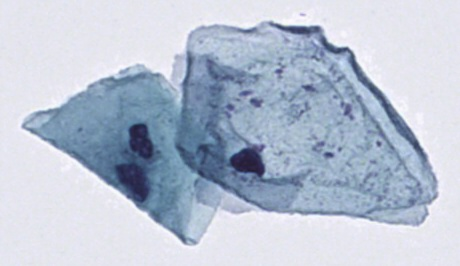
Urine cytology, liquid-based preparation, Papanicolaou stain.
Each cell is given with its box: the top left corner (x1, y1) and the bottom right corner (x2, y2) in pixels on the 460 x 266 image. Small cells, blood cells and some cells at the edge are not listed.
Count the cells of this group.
2 superficial squamous cells.
- x1=176, y1=21, x2=438, y2=225: superficial squamous cell
- x1=22, y1=65, x2=228, y2=247: superficial squamous cell